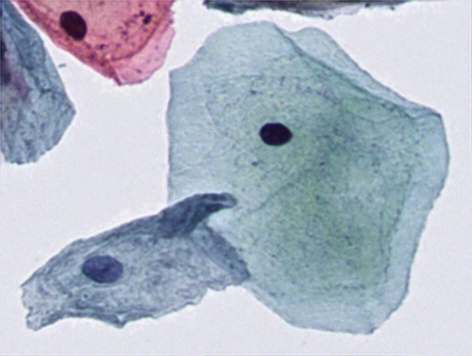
Urine cytology, liquid-based preparation, Papanicolaou stain.
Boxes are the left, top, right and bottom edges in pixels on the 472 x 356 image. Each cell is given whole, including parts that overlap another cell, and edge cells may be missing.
1. Superficial squamous epithelial cell: left=18, top=0, right=176, bottom=86
2. Superficial squamous epithelial cell: left=154, top=20, right=450, bottom=334
3. Superficial squamous epithelial cell: left=22, top=194, right=248, bottom=330
Cells identified: 3 superficial squamous cells.